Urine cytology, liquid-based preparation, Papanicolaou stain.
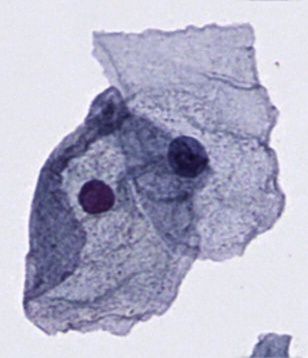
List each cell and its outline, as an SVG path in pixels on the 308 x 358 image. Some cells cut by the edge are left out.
Superficial squamous cell at d="M95 31L92 37L94 56L123 100L122 107L108 126V133L126 163L128 187L152 223L154 231L170 246L193 257L208 261H227L240 256L256 235L273 226L286 206L284 191L278 179L280 164L268 143V137L278 119V111L258 78L253 28L247 23H214L203 27L191 25L178 31Z"
Superficial squamous cell at d="M116 87L104 90L95 98L85 121L60 141L38 175L28 225L30 249L26 259L24 312L36 327L48 335L64 331H106L116 335H128L136 323L157 317L170 307L178 295L184 275L200 254L202 191L210 179V163L204 145L191 137L172 136L150 119L132 112L126 107L123 96Z"
2 superficial squamous cells.